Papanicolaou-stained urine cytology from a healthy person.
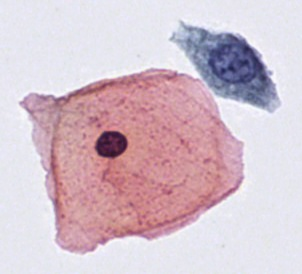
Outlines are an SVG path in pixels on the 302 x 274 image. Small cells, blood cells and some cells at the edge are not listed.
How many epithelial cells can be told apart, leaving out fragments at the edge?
In this view: 2 superficial squamous cells.
1. Superficial squamous cell: d="M177 25L172 33L173 43L188 56L195 71L219 97L249 103L265 111L278 110L279 97L272 77L261 55L241 35L212 33L191 25Z"
2. Superficial squamous cell: d="M199 79L169 69H147L123 77L95 81L61 97L29 93L21 99L23 109L33 122V143L41 155L45 187L55 211V239L58 246L69 253H91L99 245L120 237L155 239L171 235L197 221L201 214L239 189L245 175L243 145L230 132L219 115L215 97Z"